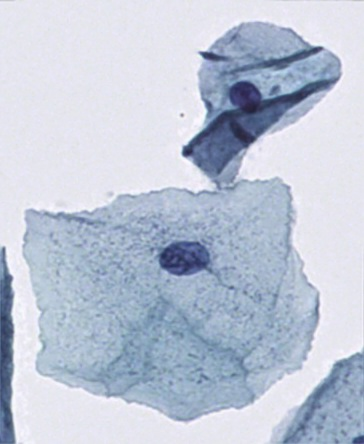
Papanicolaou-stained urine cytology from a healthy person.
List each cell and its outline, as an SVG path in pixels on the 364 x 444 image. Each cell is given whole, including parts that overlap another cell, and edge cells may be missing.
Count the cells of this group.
2 superficial squamous cells.
Superficial squamous epithelial cell at d="M337 57L323 48L306 44L288 28L268 22H246L237 25L218 38L202 56L198 84L208 119L199 133L185 146L183 156L216 185L222 188L228 186L238 176L242 155L263 134L282 130L303 117L330 92L342 75L341 63Z"
Superficial squamous epithelial cell at d="M287 183L280 178L228 182L218 190H206L197 194L182 188L127 194L103 208L87 212L27 210L22 253L30 270V282L36 296V306L40 311L42 344L36 358V370L46 378L83 388L98 396H114L133 404L150 406L178 422H191L218 410L242 408L253 403L284 376L300 370L312 348L314 334L320 322V295L306 280L302 258L292 244L296 209Z"